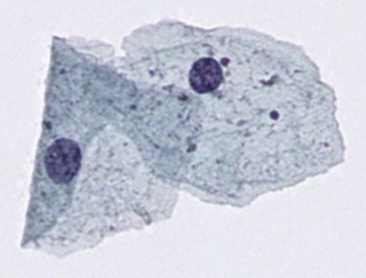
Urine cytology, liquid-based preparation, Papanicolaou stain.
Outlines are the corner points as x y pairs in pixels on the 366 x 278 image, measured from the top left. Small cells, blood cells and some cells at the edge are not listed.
Superficial squamous epithelial cell at [101 91 101 103 112 121 122 126 150 168 175 189 195 195 206 203 245 207 259 195 280 191 325 172 341 162 345 156 343 137 335 118 334 90 321 80 316 65 301 48 259 31 243 27 199 29 175 19 163 19 144 25 123 39 123 55 115 61 113 75]
Superficial squamous epithelial cell at [81 37 54 37 51 41 41 135 35 153 25 229 21 238 23 248 53 257 66 257 75 251 99 245 109 235 143 229 169 219 197 149 197 119 189 101 170 89 139 86 122 70 113 45 103 41 87 41]
Cells identified: 2 superficial squamous cells.